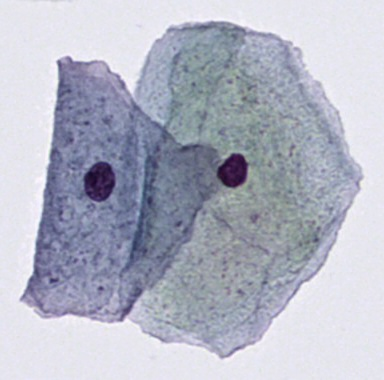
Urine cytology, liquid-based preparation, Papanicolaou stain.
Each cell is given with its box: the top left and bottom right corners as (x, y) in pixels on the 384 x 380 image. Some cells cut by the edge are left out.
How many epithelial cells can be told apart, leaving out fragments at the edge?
2 superficial squamous cells.
Superficial squamous epithelial cell at (22, 56), (218, 322)
Superficial squamous epithelial cell at (118, 22), (364, 358)